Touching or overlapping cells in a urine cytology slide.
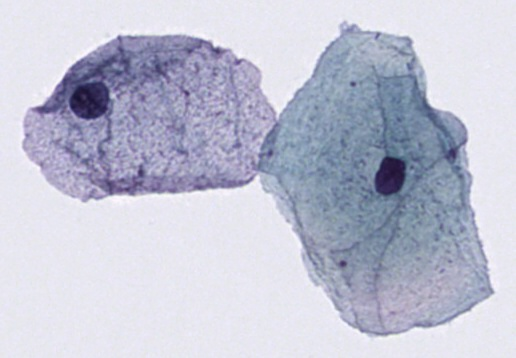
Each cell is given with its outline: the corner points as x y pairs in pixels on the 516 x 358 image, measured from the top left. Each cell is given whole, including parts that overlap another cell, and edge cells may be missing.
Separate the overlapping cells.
Cells identified: 2 superficial squamous cells.
1. Superficial squamous epithelial cell: [24 117 22 147 25 154 40 167 52 185 82 201 95 201 108 195 183 193 242 187 260 175 278 123 274 107 262 93 262 76 258 67 246 59 239 59 230 49 216 47 205 39 190 35 122 35 112 39 73 64 48 101 28 110]
2. Superficial squamous epithelial cell: [350 25 342 29 337 39 327 46 309 81 284 107 276 125 263 141 258 155 260 185 273 197 302 243 302 263 310 281 326 293 342 319 364 334 381 337 402 333 414 327 444 325 476 303 488 299 494 291 469 200 472 178 464 149 468 131 459 118 448 111 434 109 427 100 426 74 416 57 410 38 377 31 362 31]